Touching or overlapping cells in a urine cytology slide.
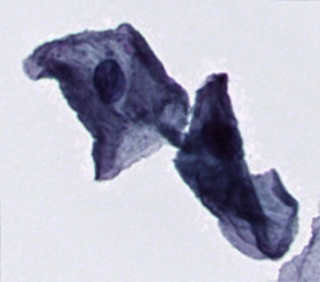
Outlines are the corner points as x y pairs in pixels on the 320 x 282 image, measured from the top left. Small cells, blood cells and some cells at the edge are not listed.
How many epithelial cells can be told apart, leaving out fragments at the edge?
2 superficial squamous cells.
- [128 23 122 23 118 29 80 31 49 41 34 50 22 63 24 73 34 81 51 78 60 83 66 103 75 110 80 122 94 139 94 177 102 183 140 159 150 157 165 143 179 145 188 121 190 99 186 89 168 76 148 43]: superficial squamous epithelial cell
- [212 73 197 91 190 130 177 145 174 167 201 204 218 218 222 235 234 247 253 259 278 261 285 256 298 235 300 205 287 192 276 170 271 169 255 177 251 175 244 158 241 133 228 97 228 76 224 73]: superficial squamous epithelial cell